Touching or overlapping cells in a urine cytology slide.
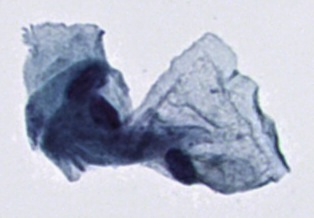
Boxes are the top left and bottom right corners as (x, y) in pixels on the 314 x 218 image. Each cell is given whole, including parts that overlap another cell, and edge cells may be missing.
Superficial squamous epithelial cell at (23, 21), (118, 151)
Superficial squamous epithelial cell at (25, 61), (163, 181)
Superficial squamous epithelial cell at (115, 33), (289, 193)
3 superficial squamous cells.